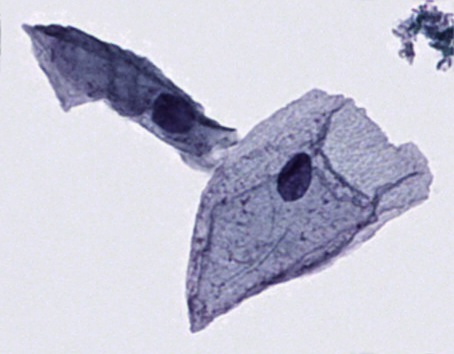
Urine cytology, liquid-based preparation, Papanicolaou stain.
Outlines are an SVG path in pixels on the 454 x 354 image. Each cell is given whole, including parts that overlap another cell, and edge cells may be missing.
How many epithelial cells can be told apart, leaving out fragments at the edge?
2 superficial squamous cells.
- d="M25 25L36 61L55 89L63 108L72 109L87 101H104L121 117L133 120L158 140L178 150L181 159L189 166L205 173L217 171L239 144V133L209 117L197 101L167 79L145 57L67 25Z": superficial squamous cell
- d="M418 146L413 143L393 145L358 104L345 95H333L320 89L311 90L256 124L241 141L228 149L203 187L199 199L185 275L190 329L201 331L221 314L271 285L323 271L371 239L382 224L421 205L429 197L431 169Z": superficial squamous cell